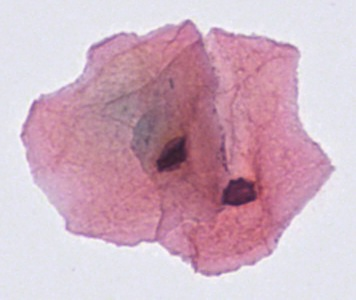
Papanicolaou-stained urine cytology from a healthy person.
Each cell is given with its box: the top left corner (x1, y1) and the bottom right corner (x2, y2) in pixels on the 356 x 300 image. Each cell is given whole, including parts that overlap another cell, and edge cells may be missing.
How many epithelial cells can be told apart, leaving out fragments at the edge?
Cells identified: 2 superficial squamous cells.
1. Superficial squamous cell: x1=20, y1=20, x2=230, y2=248
2. Superficial squamous cell: x1=132, y1=28, x2=334, y2=276